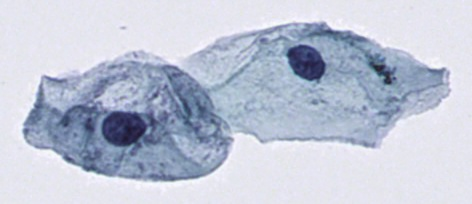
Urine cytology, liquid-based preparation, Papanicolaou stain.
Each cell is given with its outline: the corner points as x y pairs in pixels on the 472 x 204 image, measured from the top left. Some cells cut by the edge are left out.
- [172 73 172 87 193 130 200 134 219 131 244 132 262 142 332 140 364 148 376 148 398 120 427 112 442 102 450 92 450 74 446 69 424 66 401 50 382 48 366 37 346 30 334 30 324 22 292 22 274 28 226 36 183 61 182 67 174 68]: superficial squamous cell
- [22 128 22 136 29 145 53 150 66 162 94 174 146 182 200 178 212 173 226 160 234 142 231 131 216 114 208 92 182 68 140 50 126 52 81 74 70 72 64 76 43 77 38 85 34 107]: superficial squamous cell
2 superficial squamous cells.